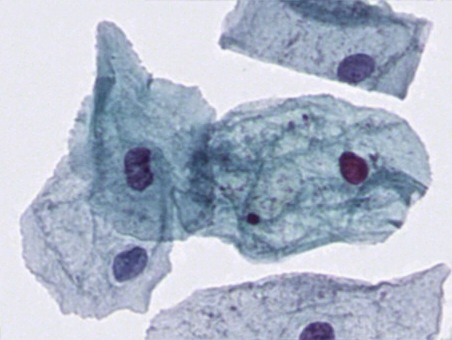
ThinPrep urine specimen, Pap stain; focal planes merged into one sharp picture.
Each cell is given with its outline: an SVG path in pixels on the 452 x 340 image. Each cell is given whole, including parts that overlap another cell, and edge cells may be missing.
Superficial squamous cell at d="M220 47L260 62L401 99L410 90V84L416 76L432 24L421 16L402 14L383 1H239L222 22Z"
Superficial squamous cell at d="M104 20L96 30L94 86L91 95L82 102L68 134L70 153L65 158L64 165L70 173L84 181L86 201L91 211L116 232L144 242H175L197 234L207 217L212 202L214 184L210 168V140L216 126V110L207 103L196 86H183L156 78L149 73L124 33L114 22Z"
Superficial squamous cell at d="M427 150L410 124L396 114L377 108L357 106L331 94L266 98L246 102L226 112L205 136L178 194L179 215L195 236H209L230 242L245 259L255 264H271L332 242L364 246L379 244L402 227L409 210L427 192L432 182Z"
Superficial squamous cell at d="M160 139L93 131L77 142L59 160L50 182L22 216L20 240L24 266L31 276L50 291L59 311L66 319L106 320L114 313L145 314L151 298L171 283L175 269L170 232L179 203L180 175L176 157Z"
Cells identified: 4 superficial squamous cells.